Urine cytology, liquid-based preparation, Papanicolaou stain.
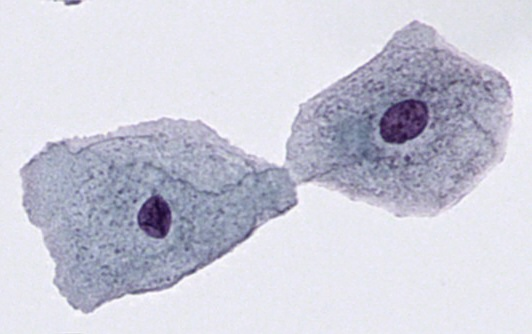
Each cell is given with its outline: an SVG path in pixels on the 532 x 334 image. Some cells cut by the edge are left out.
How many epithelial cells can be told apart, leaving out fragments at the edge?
Cells identified: 2 superficial squamous cells.
1. Superficial squamous cell: d="M510 84L496 69L474 61L447 44L430 25L413 21L396 32L382 51L367 64L301 105L286 144L284 169L297 185L316 183L338 191L349 199L383 207L397 217H434L470 193L505 155L512 124Z"
2. Superficial squamous cell: d="M292 177L285 168L244 152L204 122L168 117L124 125L106 135L54 141L44 145L38 155L20 171L22 205L28 219L42 229L44 244L56 265V287L80 313H92L106 301L124 295L170 289L185 276L220 259L253 234L260 225L291 211L297 205L298 196Z"